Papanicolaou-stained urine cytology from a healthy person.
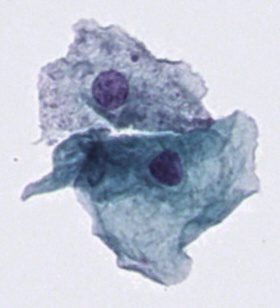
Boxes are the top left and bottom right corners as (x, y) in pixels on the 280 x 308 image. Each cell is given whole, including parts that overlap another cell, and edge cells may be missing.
Superficial squamous cell at (32, 19), (215, 147)
Superficial squamous cell at (74, 112), (260, 286)
2 superficial squamous cells.